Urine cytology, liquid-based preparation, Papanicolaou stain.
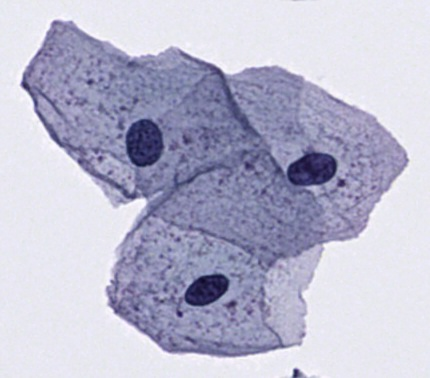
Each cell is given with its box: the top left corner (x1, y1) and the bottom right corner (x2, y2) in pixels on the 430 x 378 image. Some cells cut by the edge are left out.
Superficial squamous epithelial cell at x1=20, y1=20, x2=271, y2=207
Superficial squamous epithelial cell at x1=136, y1=64, x2=409, y2=271
Superficial squamous epithelial cell at x1=107, y1=148, x2=326, y2=357
In this view: 3 superficial squamous cells.